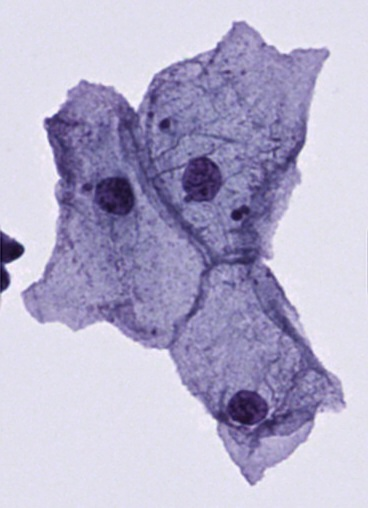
ThinPrep urine specimen, Pap stain; focal planes merged into one sharp picture.
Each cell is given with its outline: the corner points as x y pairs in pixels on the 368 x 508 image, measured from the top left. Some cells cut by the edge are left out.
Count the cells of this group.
3 superficial squamous cells.
Superficial squamous epithelial cell at [327 49 298 48 284 54 263 41 252 26 246 22 237 22 214 50 173 63 151 80 139 110 122 134 126 156 135 168 138 180 162 216 200 248 208 264 267 260 272 256 276 228 299 184 300 172 296 160 306 142 306 126 318 72 328 59]
Superficial squamous epithelial cell at [82 80 71 90 59 111 47 117 44 122 46 136 54 152 54 164 60 176 54 186 54 196 60 210 56 220 54 250 44 275 22 292 22 301 27 311 38 322 60 322 74 330 96 322 112 322 124 334 150 348 168 348 198 308 205 272 212 260 169 198 152 160 152 150 138 114 114 88]
Superficial squamous epithelial cell at [233 256 210 261 200 280 198 297 192 311 181 322 168 350 183 384 215 418 218 436 230 458 237 463 249 483 256 484 268 468 290 457 308 440 319 414 343 411 346 408 346 399 339 380 320 364 312 352 298 310 285 296 272 270 257 257]